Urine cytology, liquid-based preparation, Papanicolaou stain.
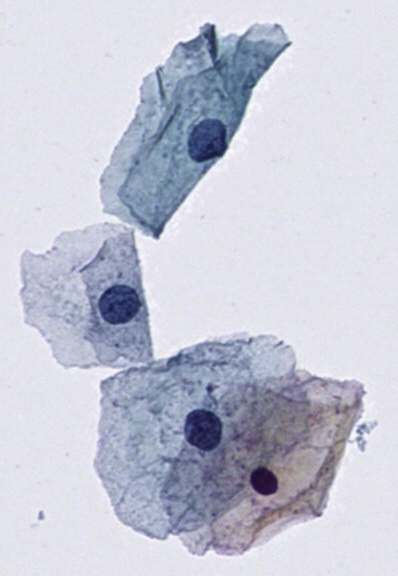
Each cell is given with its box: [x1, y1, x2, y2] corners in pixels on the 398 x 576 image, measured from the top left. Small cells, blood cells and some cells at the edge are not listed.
Superficial squamous cells: [101, 24, 289, 238]; [20, 222, 153, 370]; [94, 332, 315, 540]; [158, 368, 363, 556]
In this view: 4 superficial squamous cells.